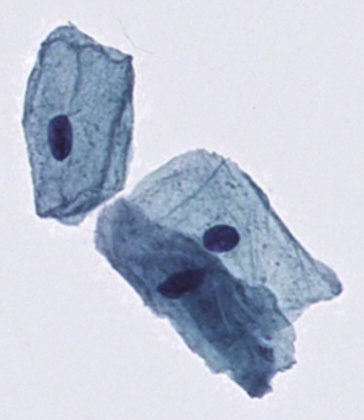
ThinPrep urine specimen, Pap stain; focal planes merged into one sharp picture.
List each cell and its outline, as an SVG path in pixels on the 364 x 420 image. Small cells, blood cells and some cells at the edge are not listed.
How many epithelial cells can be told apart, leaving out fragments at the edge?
In this view: 3 superficial squamous cells.
- d="M65 24L53 31L41 45L28 78L22 123L32 168L36 214L41 218H53L68 226H76L90 210L108 198H114L126 186L134 154V65L125 52L116 48H106L76 27Z": superficial squamous epithelial cell
- d="M124 202L122 223L132 253L129 280L152 308L170 315L185 316L219 342H231L240 338H273L287 329L311 304L331 300L342 292V282L334 270L307 253L295 241L273 211L262 190L233 161L208 150H192L180 154L138 182L130 198Z": superficial squamous epithelial cell
- d="M105 218L99 224L94 237L97 248L140 292L151 310L173 323L189 347L204 358L212 371L228 375L254 398L266 396L272 388L274 374L294 365L296 337L294 328L279 311L269 289L250 286L236 280L196 240L155 224L129 206Z": superficial squamous epithelial cell